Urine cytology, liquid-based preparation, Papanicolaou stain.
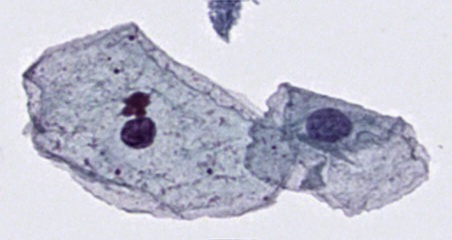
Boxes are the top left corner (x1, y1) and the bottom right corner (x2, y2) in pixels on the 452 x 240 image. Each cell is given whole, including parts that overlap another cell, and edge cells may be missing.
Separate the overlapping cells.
Cells identified: 2 superficial squamous cells.
Superficial squamous cells: x1=22, y1=22, x2=296, y2=220; x1=246, y1=82, x2=430, y2=216